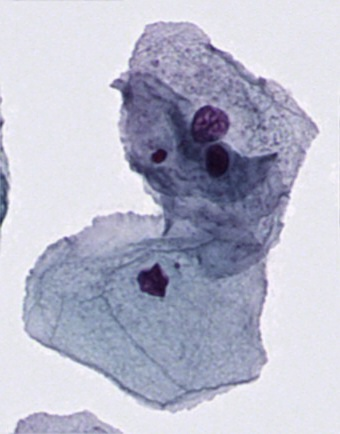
Urine cytology, liquid-based preparation, Papanicolaou stain.
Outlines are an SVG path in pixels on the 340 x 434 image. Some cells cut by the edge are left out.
1. Superficial squamous epithelial cell: d="M111 82V90L122 97L119 133L125 157L132 168L163 196L200 198L224 207L263 178L276 158L277 151L266 152L257 157H245L231 151L220 136L203 127L197 110L175 93L159 75L146 70L126 69Z"
2. Superficial squamous epithelial cell: d="M148 24L144 27L133 52L130 75L121 95L116 118L124 159L130 170L138 175L142 186L158 202L161 212L160 231L164 241L182 250L202 275L215 279L228 278L270 251L279 240L281 221L295 180L313 149L317 129L275 78L248 77L242 61L211 45L206 33L192 21Z"
3. Superficial squamous epithelial cell: d="M211 207L194 211L176 203L164 208L161 213L102 215L95 218L84 231L51 244L26 277L22 320L27 333L38 343L102 374L117 388L134 397L139 404L155 411L181 413L224 394L239 384L251 383L259 378L268 361L260 334V317L268 292L264 265L266 247L242 227Z"
Cells identified: 3 superficial squamous cells.